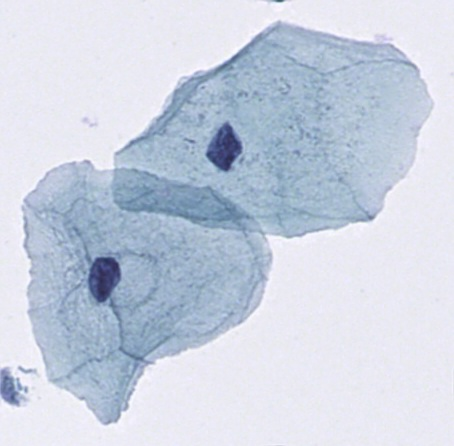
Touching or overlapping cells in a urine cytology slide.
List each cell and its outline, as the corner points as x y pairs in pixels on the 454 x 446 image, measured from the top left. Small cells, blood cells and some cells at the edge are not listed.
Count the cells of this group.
Cells identified: 2 superficial squamous cells.
Superficial squamous cell at [431 96 417 65 390 43 368 43 335 37 329 33 275 21 226 63 215 69 193 73 179 82 167 98 160 115 150 122 142 134 116 153 113 159 115 169 111 173 113 201 129 213 182 217 201 227 276 237 300 237 313 231 338 229 350 223 371 221 381 213 388 191 413 165 419 130 432 111]
Superficial squamous cell at [75 161 60 165 47 173 23 203 23 246 31 261 31 283 27 292 29 317 45 359 49 380 83 399 98 420 106 425 113 425 127 409 132 391 147 363 201 347 242 323 255 311 263 299 273 257 262 230 233 203 211 189 164 181 152 173 137 169 115 169 107 173 97 169 91 161]